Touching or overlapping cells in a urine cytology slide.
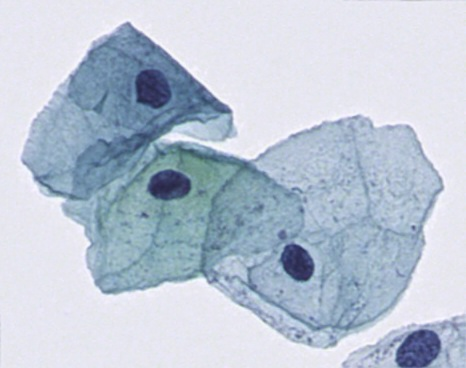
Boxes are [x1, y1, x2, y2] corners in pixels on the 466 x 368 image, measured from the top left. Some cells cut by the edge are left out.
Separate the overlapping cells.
3 superficial squamous cells.
Superficial squamous cells: [21, 22, 235, 198]; [63, 136, 305, 294]; [201, 116, 443, 348]